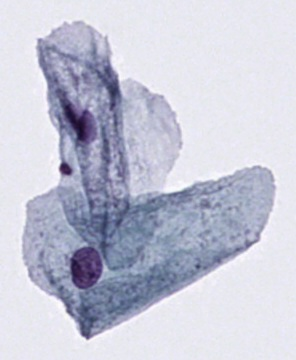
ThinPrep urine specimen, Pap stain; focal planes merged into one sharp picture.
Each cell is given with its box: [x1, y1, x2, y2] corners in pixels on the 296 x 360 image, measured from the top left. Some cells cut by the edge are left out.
Superficial squamous cells: [36, 22, 182, 270]; [22, 166, 276, 338]
Cells identified: 2 superficial squamous cells.